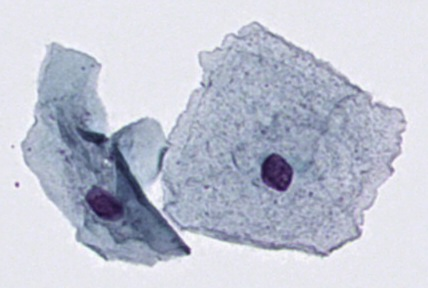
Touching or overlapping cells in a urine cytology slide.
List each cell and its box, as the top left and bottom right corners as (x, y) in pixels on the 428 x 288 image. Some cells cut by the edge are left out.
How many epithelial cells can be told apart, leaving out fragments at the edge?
In this view: 2 superficial squamous cells.
Superficial squamous cells: (160, 22), (406, 256); (22, 44), (190, 266)